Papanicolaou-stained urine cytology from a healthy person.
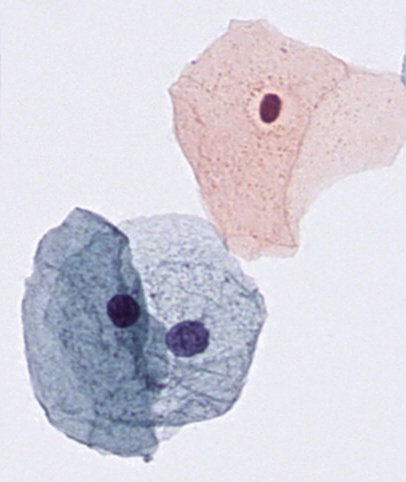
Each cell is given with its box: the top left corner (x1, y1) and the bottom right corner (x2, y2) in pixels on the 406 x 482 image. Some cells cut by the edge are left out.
Superficial squamous cells: x1=169, y1=19, x2=405, y2=261; x1=56, y1=213, x2=267, y2=449; x1=21, y1=207, x2=169, y2=461
In this view: 3 superficial squamous cells.